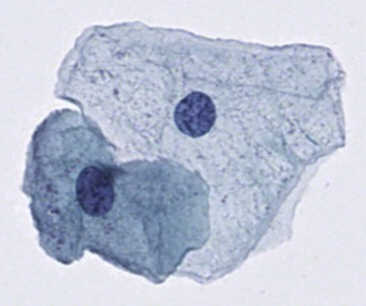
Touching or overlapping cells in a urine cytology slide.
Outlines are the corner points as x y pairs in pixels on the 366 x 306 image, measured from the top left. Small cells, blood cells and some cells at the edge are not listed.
Superficial squamous cell at [89 27 81 33 60 65 55 95 60 100 77 106 86 124 108 143 113 162 106 166 105 173 118 199 129 207 139 222 147 243 168 270 195 282 209 284 238 268 249 255 273 249 289 239 297 203 307 183 311 181 318 162 345 145 345 115 341 105 341 93 347 79 334 54 321 45 293 43 267 47 235 39 209 39 180 29 154 29 141 23]
Superficial squamous cell at [53 112 34 132 27 151 27 171 21 185 23 193 31 199 31 217 39 233 42 249 55 261 66 265 79 261 85 252 91 251 120 269 136 273 155 283 163 283 174 273 182 258 201 246 209 234 209 196 205 181 195 172 169 159 135 159 117 163 113 148 95 121 73 107 63 107]
Cells identified: 2 superficial squamous cells.